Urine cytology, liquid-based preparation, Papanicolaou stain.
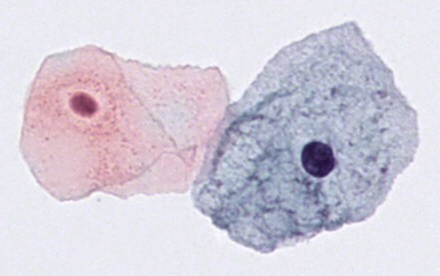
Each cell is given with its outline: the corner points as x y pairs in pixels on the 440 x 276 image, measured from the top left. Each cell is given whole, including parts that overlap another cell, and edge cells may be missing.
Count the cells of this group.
In this view: 2 superficial squamous cells.
Superficial squamous epithelial cell at [41 64 24 101 20 150 36 182 60 201 78 200 97 191 118 198 130 198 138 194 188 192 197 179 211 173 228 147 232 104 228 83 222 71 216 66 149 66 136 60 124 60 96 46 82 46 51 54]
Superficial squamous epithelial cell at [354 22 344 22 328 30 310 34 279 51 250 84 241 101 230 104 225 110 219 130 208 146 208 152 192 185 192 202 214 225 240 245 267 254 276 248 308 240 319 232 368 220 388 196 397 175 415 155 420 142 420 132 414 108 396 90 389 68 376 56 360 26]